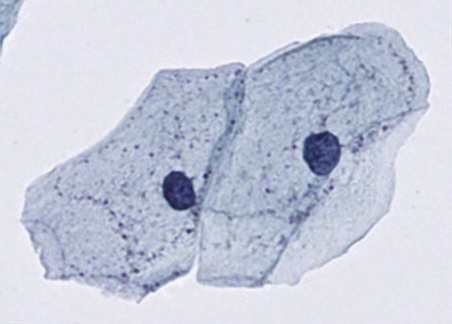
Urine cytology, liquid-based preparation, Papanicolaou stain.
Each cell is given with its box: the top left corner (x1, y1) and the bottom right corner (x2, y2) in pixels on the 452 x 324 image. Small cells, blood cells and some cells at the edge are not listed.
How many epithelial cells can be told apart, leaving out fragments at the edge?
2 superficial squamous cells.
Superficial squamous cells: x1=196, y1=22, x2=430, y2=288; x1=22, y1=62, x2=246, y2=302